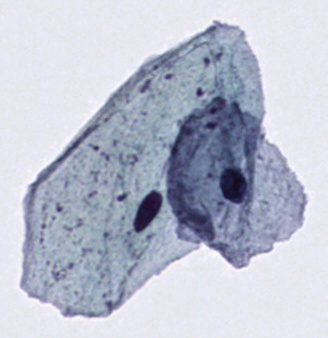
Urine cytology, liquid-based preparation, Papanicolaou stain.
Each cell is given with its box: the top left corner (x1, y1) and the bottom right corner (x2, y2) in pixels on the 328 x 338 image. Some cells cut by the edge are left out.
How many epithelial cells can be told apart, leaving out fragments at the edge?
In this view: 2 superficial squamous cells.
Superficial squamous cells: x1=21, y1=21, x2=264, y2=321; x1=166, y1=101, x2=308, y2=269